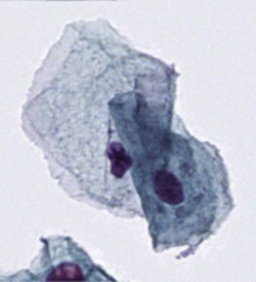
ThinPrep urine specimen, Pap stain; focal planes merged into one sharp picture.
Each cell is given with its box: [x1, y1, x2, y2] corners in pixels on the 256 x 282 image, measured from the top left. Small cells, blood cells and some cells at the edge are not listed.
- [21, 22, 180, 220]: superficial squamous cell
- [108, 90, 234, 259]: superficial squamous cell
Cells identified: 2 superficial squamous cells.